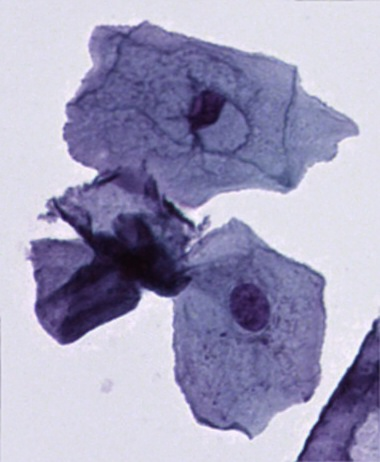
ThinPrep urine specimen, Pap stain; focal planes merged into one sharp picture.
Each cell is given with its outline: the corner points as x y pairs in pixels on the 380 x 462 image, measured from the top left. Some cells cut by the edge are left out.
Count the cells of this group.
4 superficial squamous cells.
- [62 136 71 158 82 165 115 176 122 185 140 196 164 199 184 209 196 209 210 197 242 189 288 193 298 186 310 165 334 159 338 153 338 143 346 137 358 134 360 129 353 120 304 92 294 65 262 53 245 53 232 47 186 37 146 21 130 27 99 25 92 31 88 49 94 67 83 78 79 91 66 106 66 125]: superficial squamous cell
- [53 200 50 205 53 211 77 230 99 258 112 264 124 278 164 297 176 297 187 287 192 277 188 249 198 231 192 221 179 208 165 200 144 174 129 169 105 171 86 185 71 187]: superficial squamous cell
- [110 235 86 237 83 243 40 239 30 247 31 261 43 265 35 272 38 320 53 338 64 345 96 325 128 312 140 299 139 285 120 264 124 250 119 241]: superficial squamous cell
- [234 219 196 241 187 250 182 261 181 289 174 299 174 377 199 424 216 429 238 429 249 437 256 437 275 414 290 405 309 401 320 385 320 357 326 335 326 279 316 269 276 253 244 221]: superficial squamous cell